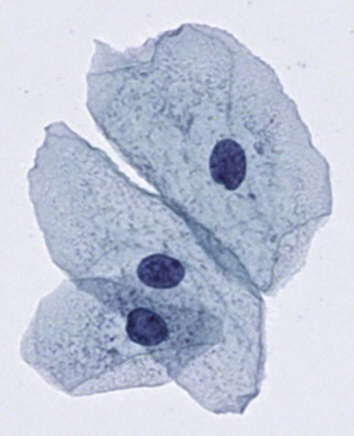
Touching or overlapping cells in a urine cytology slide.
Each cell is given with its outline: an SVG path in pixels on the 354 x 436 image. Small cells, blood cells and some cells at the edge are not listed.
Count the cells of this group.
In this view: 3 superficial squamous cells.
1. Superficial squamous epithelial cell: d="M98 44L91 68L87 72V109L102 135L116 153L185 219L226 277L260 294L279 292L307 261L311 239L331 215L333 200L329 164L311 143L295 102L286 96L275 72L231 35L204 24H182L137 48L115 52L105 44Z"
2. Superficial squamous epithelial cell: d="M53 121L46 127L39 150L35 153L29 180L31 202L53 262L79 291L109 307L191 399L215 413L244 412L263 388L268 346L266 305L244 264L225 241L206 229L171 197L141 190L100 148L89 144L64 122Z"
3. Superficial squamous epithelial cell: d="M222 319L185 287L160 271L137 270L107 275L70 276L58 282L38 301L30 327L20 343V354L47 381L80 399L110 389L153 388L168 384L194 358L217 347L223 337Z"